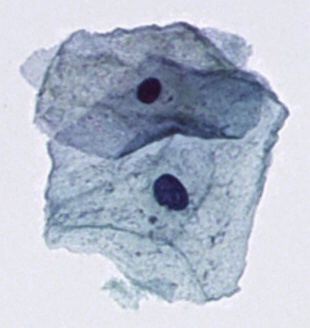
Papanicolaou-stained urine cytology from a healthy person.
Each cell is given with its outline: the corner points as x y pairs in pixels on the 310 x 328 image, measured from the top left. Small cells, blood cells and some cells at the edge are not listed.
- [271 89 260 74 243 68 251 56 251 46 241 36 227 34 215 28 199 30 185 22 173 22 167 26 118 28 105 34 77 30 49 56 49 62 37 84 33 121 42 133 67 146 102 158 118 158 173 134 211 140 240 138 257 122 263 102]: superficial squamous cell
- [287 106 270 89 267 80 258 73 249 70 227 70 196 76 172 76 165 80 165 94 159 98 151 98 138 91 123 92 101 104 77 112 49 138 47 143 51 171 45 186 45 244 50 248 66 248 76 254 100 254 115 263 135 285 167 302 208 304 236 294 245 268 247 242 255 210 263 194 267 172 273 159 273 148 281 126 289 115]: superficial squamous cell
In this view: 2 superficial squamous cells.